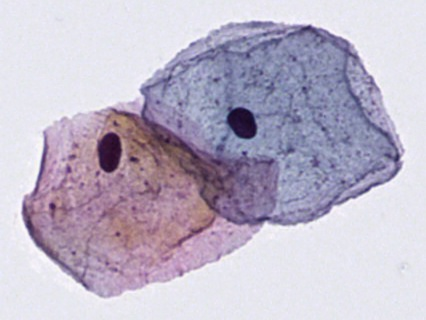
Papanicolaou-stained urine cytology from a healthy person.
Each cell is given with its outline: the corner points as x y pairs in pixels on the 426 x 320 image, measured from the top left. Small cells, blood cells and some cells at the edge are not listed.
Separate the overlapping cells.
In this view: 2 superficial squamous cells.
Superficial squamous cell at [142 84 141 118 151 143 191 176 213 210 236 222 268 222 277 226 296 226 326 215 339 203 391 180 401 167 403 146 393 128 393 122 383 108 375 80 365 70 351 43 315 26 287 26 279 22 225 24 203 39 189 44 166 67]
Superficial squamous cell at [275 166 259 158 242 162 227 162 215 158 153 121 140 108 131 104 119 104 97 112 84 112 63 118 43 132 41 172 36 189 25 197 23 202 23 220 34 242 62 271 89 292 103 298 115 298 127 290 138 290 147 284 171 281 195 268 213 263 247 244 274 208 277 195]